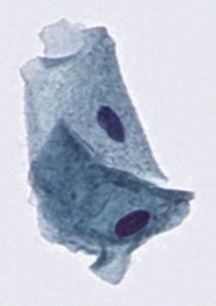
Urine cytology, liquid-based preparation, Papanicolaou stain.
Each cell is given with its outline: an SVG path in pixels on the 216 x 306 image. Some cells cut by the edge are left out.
Superficial squamous cell at d="M60 21L45 27L40 35L46 55L30 59L21 69L24 80V117L30 154L28 179L38 199L57 218L75 225H89L104 215L108 198L112 193H133L143 185L158 187L162 176L122 81L116 46L105 27L86 29L68 21Z"
Superficial squamous cell at d="M54 129L49 138L30 155L28 182L38 198V229L46 241L63 245L70 251L94 256L96 261L93 271L106 283L116 285L123 280L128 271L133 250L184 221L190 214L196 197L190 191L165 189L103 165L69 128Z"
In this view: 2 superficial squamous cells.